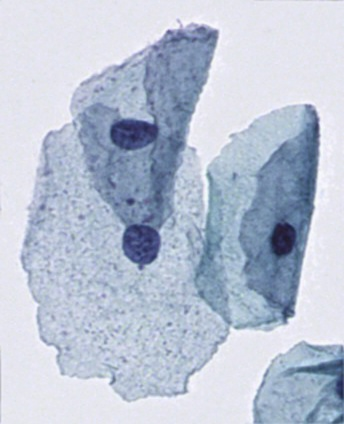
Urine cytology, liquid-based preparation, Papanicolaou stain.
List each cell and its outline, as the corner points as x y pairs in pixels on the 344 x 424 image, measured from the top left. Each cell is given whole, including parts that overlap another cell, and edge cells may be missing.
- [210 26 191 24 168 30 155 44 120 66 100 71 79 85 74 92 70 111 86 173 98 196 124 224 154 226 168 214 174 174 186 148 190 120 208 79 218 40 217 31]: superficial squamous cell
- [311 104 287 106 258 118 246 130 234 134 206 170 210 209 206 254 196 273 196 284 205 303 234 329 271 332 294 315 318 184 320 124 318 112]: superficial squamous cell
- [91 107 79 114 73 123 46 135 40 152 36 186 20 254 28 276 28 288 32 298 38 302 38 334 44 343 57 351 58 370 70 378 106 379 117 395 125 400 184 395 192 374 216 354 230 333 226 318 228 288 214 255 210 215 204 195 202 163 195 149 184 142 172 142 161 137 149 121 120 116 112 108 103 105]: superficial squamous cell
In this view: 3 superficial squamous cells.